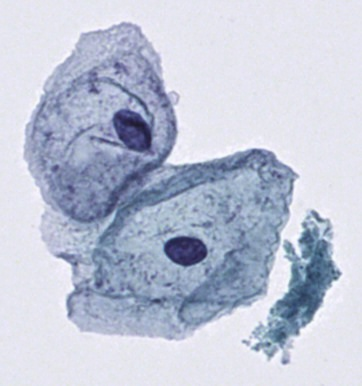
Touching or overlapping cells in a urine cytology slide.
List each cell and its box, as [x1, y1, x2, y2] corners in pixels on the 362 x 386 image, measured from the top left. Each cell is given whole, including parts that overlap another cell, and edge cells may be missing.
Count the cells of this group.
Cells identified: 2 superficial squamous cells.
Superficial squamous cells: [23, 22, 178, 225]; [41, 149, 299, 338]